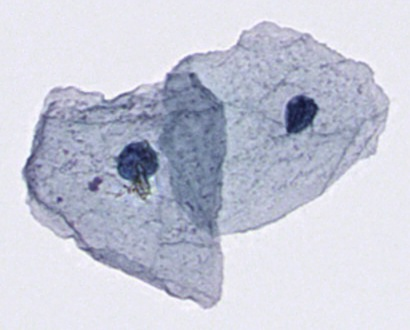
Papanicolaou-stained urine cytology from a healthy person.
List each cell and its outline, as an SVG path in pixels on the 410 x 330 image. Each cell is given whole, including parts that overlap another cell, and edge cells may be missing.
1. Superficial squamous cell: d="M370 66L346 58L301 31L279 27L271 21H265L245 31L236 45L226 51L196 53L179 61L161 86L163 124L159 147L165 161L168 185L190 220L216 235H234L267 226L319 196L351 166L372 156L379 145L380 133L386 123L389 99L375 83Z"
2. Superficial squamous cell: d="M53 89L43 103L41 117L35 128L31 157L23 168V179L27 184V205L36 220L61 238L74 240L81 251L99 263L147 281L179 299H190L204 309L215 307L223 295V253L219 245V213L223 204V167L227 153V124L220 100L197 77L183 71H171L161 83L141 85L115 99H105L99 92L81 91L73 87Z"
In this view: 2 superficial squamous cells.